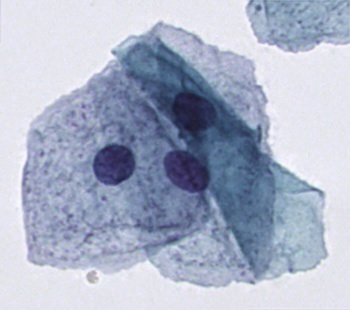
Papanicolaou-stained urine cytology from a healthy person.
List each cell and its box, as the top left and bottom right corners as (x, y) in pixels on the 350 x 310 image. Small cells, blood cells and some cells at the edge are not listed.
- (21, 57), (215, 273): superficial squamous epithelial cell
- (113, 23), (329, 287): superficial squamous epithelial cell
Cells identified: 2 superficial squamous cells.